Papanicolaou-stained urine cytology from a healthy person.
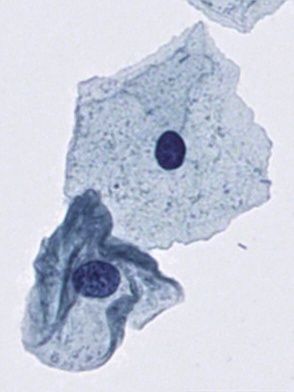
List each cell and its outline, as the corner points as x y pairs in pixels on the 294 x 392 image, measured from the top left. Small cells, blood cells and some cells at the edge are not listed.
- [203 22 191 25 137 65 108 78 97 76 83 80 77 88 77 108 65 160 63 194 69 198 72 206 81 210 98 235 115 236 143 252 165 250 176 242 205 240 225 230 241 212 263 205 271 196 267 173 271 155 269 136 253 118 251 108 237 94 238 67 222 55]: superficial squamous cell
- [93 192 85 192 71 199 63 224 42 244 35 260 35 284 29 292 21 323 21 340 25 350 44 365 68 372 86 372 103 365 122 342 127 328 141 329 167 308 185 300 183 286 160 271 153 256 111 234 111 212 103 200]: superficial squamous cell
Cells identified: 2 superficial squamous cells.